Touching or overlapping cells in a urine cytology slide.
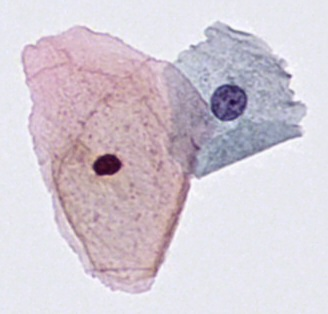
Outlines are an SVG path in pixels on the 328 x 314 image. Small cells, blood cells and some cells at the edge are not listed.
- d="M226 23L211 24L204 31V41L180 53L176 63L169 67L163 78L170 107L168 151L192 177H204L284 141L298 139L304 132L302 121L306 107L294 94L289 67L263 40L252 33L229 27Z": superficial squamous epithelial cell
- d="M77 25L60 35L44 36L27 45L22 51V68L32 97L28 129L32 136L34 153L43 181L52 195L57 227L72 251L80 257L86 272L116 291L146 293L167 256L188 199L190 179L203 167L206 151L218 134V123L204 97L176 65L146 55L120 38Z": superficial squamous epithelial cell
Cells identified: 2 superficial squamous cells.